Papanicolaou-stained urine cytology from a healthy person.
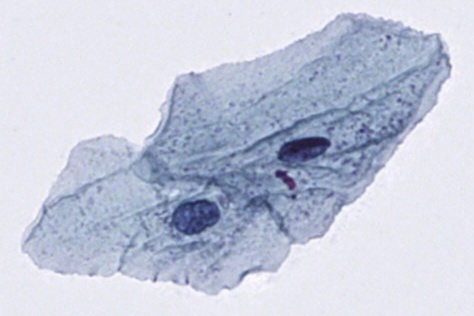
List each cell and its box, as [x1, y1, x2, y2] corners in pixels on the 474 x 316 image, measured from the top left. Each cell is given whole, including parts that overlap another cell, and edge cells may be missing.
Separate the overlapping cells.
Cells identified: 2 superficial squamous cells.
1. Superficial squamous cell: [135, 12, 451, 244]
2. Superficial squamous cell: [21, 136, 292, 297]